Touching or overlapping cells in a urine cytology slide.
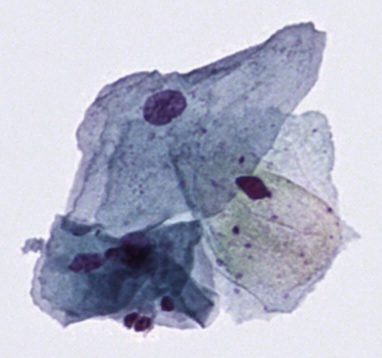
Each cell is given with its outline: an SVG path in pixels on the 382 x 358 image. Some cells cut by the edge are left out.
- d="M324 33L316 27L294 23L274 32L263 42L195 72L135 75L114 82L101 90L88 106L76 136L77 169L57 220L49 255L50 263L76 265L111 260L133 240L164 230L185 214L219 208L252 171L256 172L261 159L296 106L311 91L325 43Z": superficial squamous cell
- d="M179 109L152 129L147 143V159L152 169L162 172L173 181L195 220L191 225L193 249L187 265L190 277L214 294L219 305L235 322L244 323L279 313H290L302 304L311 289L321 281L338 253L359 238L358 232L341 221L337 211V189L333 184L335 144L327 117L319 111L291 115L253 105H226L214 109L189 105Z": superficial squamous cell
- d="M57 216L51 225V237L35 265L30 291L34 303L63 325L92 317L122 315L131 305L143 278L144 267L139 248L124 239L115 241L97 226L73 220L67 215Z": superficial squamous cell
- d="M209 224L204 219H196L122 236L113 250L110 269L83 289L70 309L69 321L103 318L135 328L155 323L158 326L185 330H208L215 327V324H220L225 311L226 295L212 267Z": superficial squamous cell
Cells identified: 4 superficial squamous cells.